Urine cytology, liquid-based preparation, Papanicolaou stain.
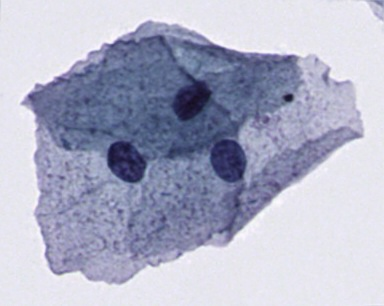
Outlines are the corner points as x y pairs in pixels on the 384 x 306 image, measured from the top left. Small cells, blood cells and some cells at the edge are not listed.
1. Superficial squamous epithelial cell: [30 99 51 139 61 150 124 153 149 160 188 162 220 155 230 150 250 116 263 118 284 107 294 98 298 85 303 81 300 77 302 68 298 65 298 56 242 55 224 45 200 45 178 37 158 35 139 42 118 41 97 65 89 64 82 75 73 75 67 80 60 79 50 88 34 91 30 94]
2. Superficial squamous epithelial cell: [354 83 347 79 339 83 331 81 329 76 332 69 313 55 284 61 268 57 254 58 242 62 231 71 212 69 201 75 182 123 174 132 163 156 151 168 142 198 129 212 129 224 136 235 133 240 136 248 134 260 165 267 199 247 224 246 279 194 294 186 343 146 361 139 364 128 362 116 357 109]
3. Superficial squamous epithelial cell: [262 66 175 23 164 27 158 20 149 20 130 35 121 35 111 44 103 42 84 61 77 61 68 72 47 84 33 84 24 93 20 103 28 105 34 111 37 122 34 161 38 200 34 214 43 236 46 264 51 269 63 272 80 271 90 282 100 281 119 286 140 267 153 268 160 261 169 262 182 253 193 251 213 234 227 231 237 213 239 193 245 185 243 175 237 171 233 162 236 152 237 111 246 103 254 85 264 77]
3 superficial squamous cells.